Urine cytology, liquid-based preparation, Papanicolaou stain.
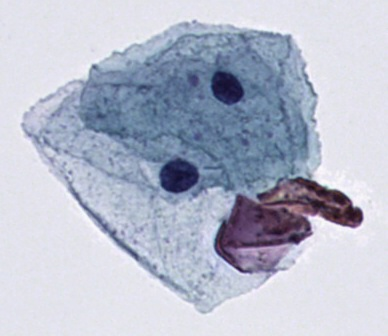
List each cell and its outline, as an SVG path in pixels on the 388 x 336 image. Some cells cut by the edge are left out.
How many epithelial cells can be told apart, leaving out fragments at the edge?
2 superficial squamous cells.
Superficial squamous epithelial cell at d="M89 72L78 103L80 117L89 129L108 138L117 153L124 158L143 160L163 168L191 164L210 180L223 182L236 191L251 194L259 200H266L286 180L312 177L322 161V144L314 118L318 96L306 75L305 62L295 40L286 34L244 30L226 24L181 22L170 26L144 44L130 47L94 64Z"
Superficial squamous epithelial cell at d="M113 56L94 65L87 80H73L36 102L22 118V129L42 161L75 197L84 212L101 231L113 239L117 247L142 264L165 287L203 314H208L228 298L254 289L274 273L293 265L298 258L301 243L312 231L308 220L290 211L284 202L282 186L297 173L290 168L291 153L266 115L285 69L283 57H257L239 66L207 65L173 53L158 56L142 64H135L123 55Z"